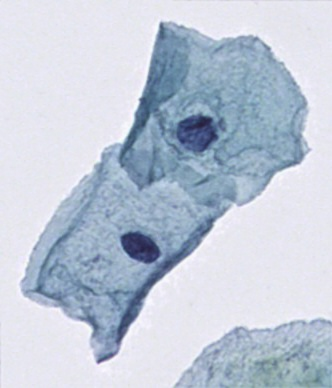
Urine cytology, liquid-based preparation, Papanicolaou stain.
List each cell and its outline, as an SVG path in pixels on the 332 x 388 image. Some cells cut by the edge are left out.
- d="M163 22L158 30L148 71V82L136 110L134 124L120 149L121 166L142 188L169 180L182 188L189 199L206 208L224 212L234 204H247L268 186L277 172L295 166L307 155L309 147L302 135L308 117L305 96L285 65L260 38L236 36L214 40L174 22Z": superficial squamous cell
- d="M229 177L220 174L205 176L163 148L109 146L101 154L94 170L81 179L72 194L59 206L36 242L28 260L26 274L20 282L23 294L41 306L60 308L72 320L88 325L92 330L90 344L94 360L100 364L105 363L120 352L124 334L144 306V300L153 285L204 240L216 220L234 204Z": superficial squamous cell
Cells identified: 2 superficial squamous cells.